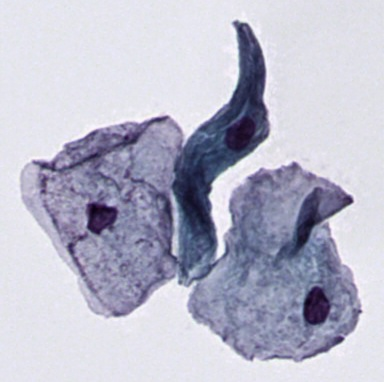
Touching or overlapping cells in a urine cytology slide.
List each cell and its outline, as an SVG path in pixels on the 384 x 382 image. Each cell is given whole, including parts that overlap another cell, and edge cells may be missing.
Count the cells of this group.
In this view: 4 superficial squamous cells.
- d="M241 21L233 22L241 49L239 84L233 98L188 142L178 160L177 178L183 186L201 191L210 188L211 191L221 175L251 156L268 139L272 119L264 96L267 77L265 54L258 37Z": superficial squamous epithelial cell
- d="M166 115L148 119L144 123H122L102 127L66 144L53 160L36 159L26 163L22 169L20 192L23 202L51 238L60 257L77 275L85 301L98 315L123 317L143 304L158 287L178 277L180 263L172 253L176 231V210L172 195L184 135L177 122Z": superficial squamous epithelial cell
- d="M201 163L178 164L173 166L171 191L174 197L176 224L173 246L174 276L182 289L204 277L210 270L214 258L216 227L212 213L213 190Z": superficial squamous epithelial cell
- d="M298 163L287 164L278 169H262L231 194L228 203L231 226L222 235L223 255L208 274L192 287L188 300V309L196 322L219 336L240 357L250 361H305L328 352L354 331L362 313L354 275L338 257L336 242L328 223L332 215L350 207L354 201L347 192L327 179L310 175Z": superficial squamous epithelial cell